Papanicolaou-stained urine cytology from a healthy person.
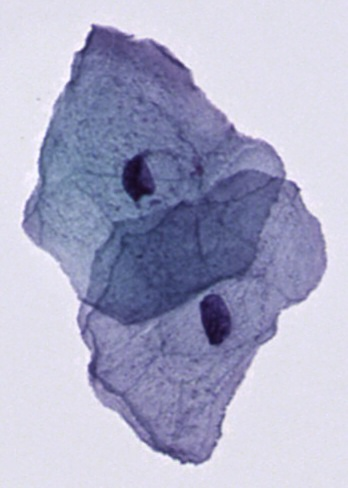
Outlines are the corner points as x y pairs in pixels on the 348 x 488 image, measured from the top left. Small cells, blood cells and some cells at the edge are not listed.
1. Superficial squamous cell: [94 26 83 48 73 56 70 82 64 86 54 105 52 120 44 136 38 159 40 179 24 206 22 230 36 246 57 259 83 301 118 320 143 322 168 308 188 302 213 282 235 278 248 268 254 255 258 232 286 181 286 175 276 150 262 140 238 132 230 120 209 103 204 92 193 81 190 70 162 44 152 40 134 39 110 26]
2. Superficial squamous cell: [291 180 253 170 233 174 220 180 198 201 176 206 156 216 129 220 120 225 98 254 90 282 82 297 83 302 76 314 80 336 92 354 88 365 88 381 98 400 118 412 149 447 160 454 166 454 184 464 202 464 209 459 222 433 227 406 242 384 258 348 275 337 281 312 307 299 326 272 328 256 322 228 318 219 305 207 297 184]
2 superficial squamous cells.